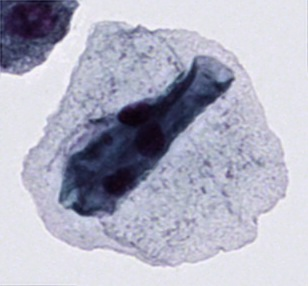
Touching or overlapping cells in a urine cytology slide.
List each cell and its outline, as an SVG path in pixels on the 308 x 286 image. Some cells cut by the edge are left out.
Superficial squamous epithelial cell at d="M233 71L214 54L201 51L192 57L185 75L177 85L125 105L106 130L65 164L59 184L60 208L66 213L80 217L112 219L135 184L156 175L182 136L229 93L236 82Z"
Superficial squamous epithelial cell at d="M94 24L87 34L79 60L54 111L45 120L37 142L27 152L22 163L21 181L51 235L61 246L75 250H132L141 253L150 263L163 268L185 266L258 241L261 237L259 216L262 211L275 207L281 197L283 199L290 170L283 140L273 132L261 98L254 91L245 67L222 42L196 28H154L143 23L124 21Z"
In this view: 2 superficial squamous cells.